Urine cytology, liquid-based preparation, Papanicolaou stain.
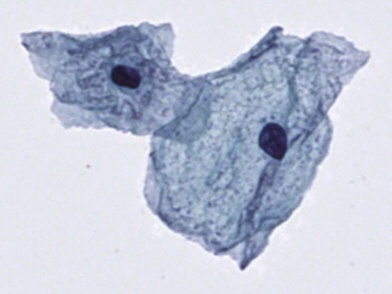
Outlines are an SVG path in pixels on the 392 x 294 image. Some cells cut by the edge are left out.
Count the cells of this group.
2 superficial squamous cells.
Superficial squamous cell at d="M212 105L203 77L186 76L173 65L174 27L169 23H141L104 33L35 31L22 35V45L32 59V66L41 78L49 82L54 93L52 112L66 127L116 129L134 135H172L180 139H192L206 127Z"
Superficial squamous cell at d="M343 37L316 31L306 39H300L287 34L278 25L271 28L248 53L226 68L196 77L192 99L175 118L150 137L144 197L153 214L169 228L186 239L196 241L207 251L215 255L230 256L242 269L250 265L265 249L271 232L292 214L312 185L318 166L330 149L334 133L328 119V111L340 95L342 87L370 59V54L355 48Z"